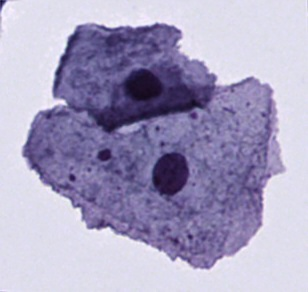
ThinPrep urine specimen, Pap stain; focal planes merged into one sharp picture.
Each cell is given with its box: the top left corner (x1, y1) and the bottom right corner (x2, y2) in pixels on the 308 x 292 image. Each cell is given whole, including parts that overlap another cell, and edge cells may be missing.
Superficial squamous cells: x1=52, y1=24, x2=216, y2=130; x1=22, y1=57, x2=287, y2=272
2 superficial squamous cells.